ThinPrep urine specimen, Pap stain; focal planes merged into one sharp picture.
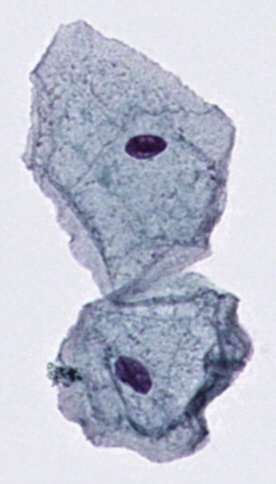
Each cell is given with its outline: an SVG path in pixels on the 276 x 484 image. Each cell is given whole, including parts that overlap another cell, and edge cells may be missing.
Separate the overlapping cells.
Cells identified: 2 superficial squamous cells.
Superficial squamous cell at d="M76 20L59 28L41 61L30 74L32 128L28 133L22 159L36 178L40 190L54 203L58 223L69 234L71 253L91 271L101 293L118 306H137L171 287L183 271L211 254V232L226 206L228 166L236 130L232 120L220 108L204 102L175 75L134 48L126 46L124 42L104 37L88 23Z"
Superficial squamous cell at d="M235 295L217 291L202 274L184 272L171 278L136 281L86 304L75 325L62 340L57 361L46 368V376L58 388L60 412L77 423L93 445L99 448H125L154 462H173L178 458L192 456L205 448L210 440L204 416L206 406L231 386L254 354L252 340L238 321L239 300Z"